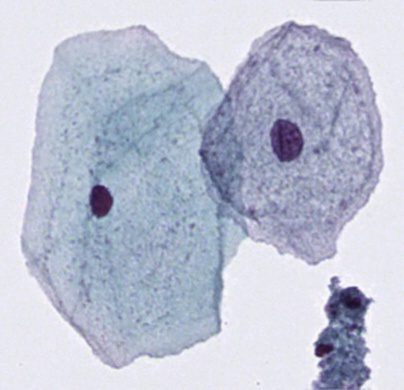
Papanicolaou-stained urine cytology from a healthy person.
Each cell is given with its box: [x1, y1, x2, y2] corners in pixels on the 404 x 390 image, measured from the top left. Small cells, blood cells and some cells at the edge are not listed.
Superficial squamous epithelial cell at [198, 21, 384, 265]
Superficial squamous epithelial cell at [20, 25, 246, 369]
Cells identified: 2 superficial squamous cells.